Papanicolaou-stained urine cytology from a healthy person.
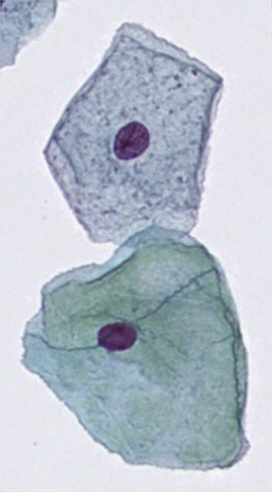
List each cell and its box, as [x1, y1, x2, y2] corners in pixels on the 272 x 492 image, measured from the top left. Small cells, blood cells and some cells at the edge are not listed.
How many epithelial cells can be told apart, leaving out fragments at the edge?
Cells identified: 2 superficial squamous cells.
Superficial squamous cells: [44, 22, 224, 252]; [22, 226, 250, 470]